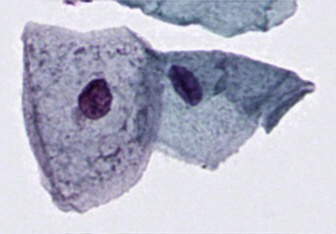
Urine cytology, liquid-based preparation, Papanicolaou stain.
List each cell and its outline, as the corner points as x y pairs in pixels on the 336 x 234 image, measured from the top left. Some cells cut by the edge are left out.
1. Superficial squamous cell: [150 50 144 58 138 78 138 136 148 149 155 149 162 155 209 171 218 169 258 129 268 133 274 130 292 105 315 91 313 83 298 77 294 71 221 49]
2. Superficial squamous cell: [30 22 25 25 22 32 22 113 26 134 38 161 40 181 55 205 69 213 84 213 126 193 135 186 145 171 162 120 164 75 149 42 124 25 76 33 63 27]
In this view: 2 superficial squamous cells.